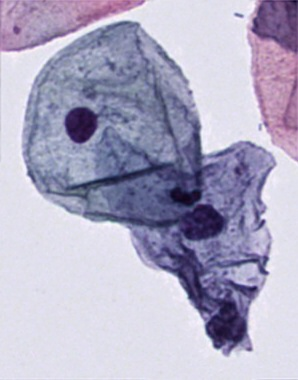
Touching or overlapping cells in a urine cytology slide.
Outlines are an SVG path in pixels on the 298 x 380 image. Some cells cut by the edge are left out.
Superficial squamous epithelial cell at d="M117 22L82 36L55 54L38 73L25 109L23 158L27 173L39 192L71 214L85 216L93 222L112 220L125 226H164L196 205L201 198V121L191 87L176 63L139 24L129 21Z"
Superficial squamous epithelial cell at d="M106 126L103 136L93 149L96 183L107 196L112 215L130 231L138 259L149 269L169 271L175 275L201 316L222 358L229 356L235 348L249 353L251 344L248 322L252 301L263 287L271 248V234L264 220L268 207L262 188L265 179L276 167L275 156L249 140H238L215 154L199 155L180 163L167 164L129 146L119 133Z"
In this view: 2 superficial squamous cells.